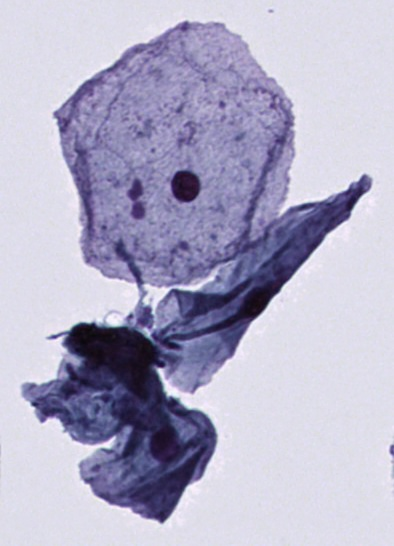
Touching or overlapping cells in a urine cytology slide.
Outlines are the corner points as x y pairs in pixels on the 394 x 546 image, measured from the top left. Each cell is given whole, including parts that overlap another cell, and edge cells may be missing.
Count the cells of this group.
Cells identified: 2 superficial squamous cells.
1. Superficial squamous cell: [225 25 185 21 149 43 131 47 117 63 83 83 68 102 55 111 64 159 79 195 82 257 87 265 97 268 105 276 155 287 189 287 199 284 227 264 243 258 253 260 251 271 255 271 279 242 277 223 287 199 289 169 295 154 293 111 290 101 278 84 263 73 252 57 247 43]
2. Superficial squamous cell: [125 395 119 403 121 428 111 447 97 449 80 465 79 475 102 499 163 523 170 518 183 493 204 473 217 447 217 430 204 412 187 406 177 398 168 397 152 401 137 395]